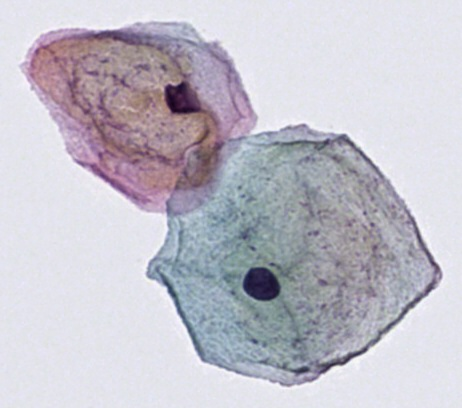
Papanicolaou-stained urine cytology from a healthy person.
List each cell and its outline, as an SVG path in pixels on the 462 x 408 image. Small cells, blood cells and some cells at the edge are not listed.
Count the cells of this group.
Cells identified: 2 superficial squamous cells.
Superficial squamous cell at d="M40 35L21 63L22 74L37 98L49 110L73 160L147 212L185 216L201 207L217 192L230 156L255 130L257 116L245 94L235 64L221 44L206 42L187 22H140L115 30L62 28Z"
Superficial squamous cell at d="M303 124H292L277 131L259 132L243 138L205 142L193 149L167 202V235L159 252L145 267L147 277L163 285L171 296L193 340V346L203 361L212 366L252 378L269 380L282 386L308 384L329 369L349 363L368 351L391 332L411 308L435 290L443 276L421 237L409 208L381 170L345 135L319 132Z"